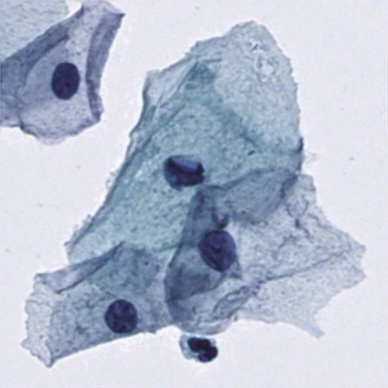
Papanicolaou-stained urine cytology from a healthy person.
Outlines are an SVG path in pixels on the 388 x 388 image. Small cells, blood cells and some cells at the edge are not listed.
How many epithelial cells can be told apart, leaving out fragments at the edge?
3 superficial squamous cells.
Superficial squamous epithelial cell at d="M255 22H244L235 26L221 38L198 42L186 58L174 66L163 70H151L146 74L142 90V115L130 134L124 164L110 180L102 205L77 229L64 248L71 268L79 277L116 298H128L161 273L163 266L167 265L164 298L175 322L183 328L192 327L206 315L217 298L225 296L230 300L235 299L246 290L230 228L234 224H262L279 213L293 194L304 163L300 111L296 102V84L290 62L279 51L274 38Z"
Superficial squamous epithelial cell at d="M365 248L328 222L316 198V187L312 178L283 166H266L251 170L226 184H205L199 188L182 226L180 245L166 270L164 293L179 327L194 334L214 336L225 331L235 320H262L290 323L320 338L322 331L316 321L318 312L340 290L362 282V259Z"
Superficial squamous epithelial cell at d="M186 291L171 288L164 281V264L160 258L134 246H116L91 260L35 276L32 293L26 300L28 321L24 346L37 359L50 366L58 358L110 340L142 332H158L178 319L186 301Z"